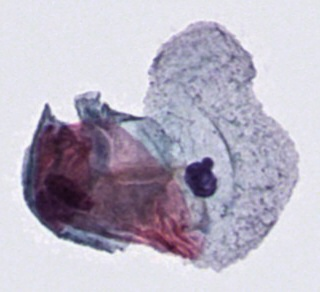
Papanicolaou-stained urine cytology from a healthy person.
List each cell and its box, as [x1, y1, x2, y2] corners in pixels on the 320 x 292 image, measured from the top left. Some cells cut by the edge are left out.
Superficial squamous cells: [84, 22, 298, 270]; [22, 104, 168, 252]
Cells identified: 2 superficial squamous cells.